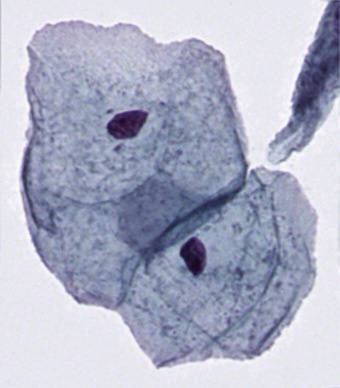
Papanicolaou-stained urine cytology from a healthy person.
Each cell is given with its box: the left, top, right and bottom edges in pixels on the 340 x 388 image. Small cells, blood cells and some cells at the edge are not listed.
Superficial squamous cells: left=20, top=22, right=250, bottom=310; left=118, top=167, right=321, bottom=368
Cells identified: 2 superficial squamous cells.